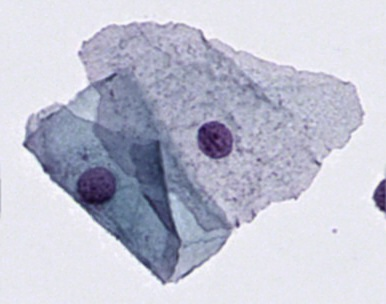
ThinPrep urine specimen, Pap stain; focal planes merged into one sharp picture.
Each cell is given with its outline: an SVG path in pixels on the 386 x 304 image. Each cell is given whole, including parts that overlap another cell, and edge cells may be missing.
- d="M79 50V58L85 66L87 79L97 97L93 119L97 136L114 163L132 175L147 196H165L175 200L181 210L199 226L214 232H230L235 226L253 221L267 204L295 200L301 196L318 175L330 152L343 148L363 121V108L355 86L350 82L319 72H303L290 66L259 60L252 54L235 51L224 42L206 38L195 27L178 22H131L125 26L110 25L85 41Z": superficial squamous epithelial cell
- d="M117 71L78 93L71 103L54 102L30 116L25 130V148L53 181L65 188L100 225L124 243L161 282L172 284L185 278L217 254L227 240L231 227L215 203L196 190L173 162L159 119L143 86L129 73Z": superficial squamous epithelial cell
In this view: 2 superficial squamous cells.